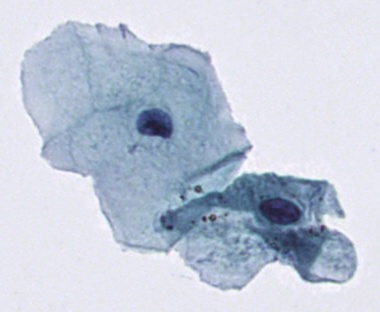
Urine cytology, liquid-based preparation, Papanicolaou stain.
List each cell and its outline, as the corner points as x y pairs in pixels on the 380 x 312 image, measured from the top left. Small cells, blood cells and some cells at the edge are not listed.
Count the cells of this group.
2 superficial squamous cells.
- [66 22 24 54 20 73 26 111 42 134 42 156 54 168 91 177 100 208 110 222 114 238 119 245 148 254 170 251 214 208 240 170 250 151 250 142 245 130 235 122 230 113 212 60 204 51 184 44 149 46 135 37 126 24 103 26]: superficial squamous epithelial cell
- [153 222 153 230 161 241 177 251 181 260 195 269 207 284 222 290 238 291 264 267 275 262 291 267 306 284 344 285 357 267 357 256 350 239 343 233 328 229 324 222 326 214 335 218 344 217 332 180 293 178 271 172 238 175 222 191 201 195 179 208 167 209]: superficial squamous epithelial cell